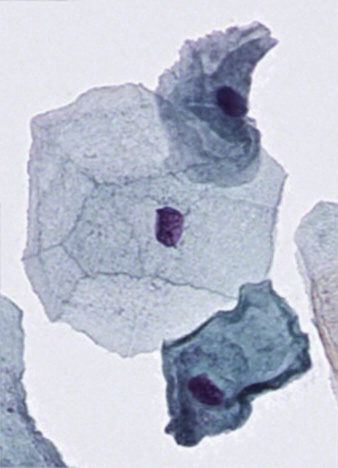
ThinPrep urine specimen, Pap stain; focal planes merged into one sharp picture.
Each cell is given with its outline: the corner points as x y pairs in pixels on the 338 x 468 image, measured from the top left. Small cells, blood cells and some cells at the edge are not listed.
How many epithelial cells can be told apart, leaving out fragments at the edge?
Cells identified: 3 superficial squamous cells.
1. Superficial squamous cell: [259 22 247 26 232 26 197 40 189 40 181 46 176 65 166 70 159 80 155 107 171 144 167 167 184 173 199 184 234 188 248 181 263 153 261 134 255 120 249 116 249 94 255 66 275 46 275 40 268 29]
2. Superficial squamous cell: [141 84 89 89 69 106 35 115 29 122 31 150 27 163 29 205 27 244 23 252 25 274 49 320 67 322 69 326 88 335 96 344 126 358 153 352 168 341 183 337 215 310 237 301 247 286 261 284 269 279 277 242 279 207 287 177 281 166 261 148 261 136 255 122 234 118 215 108 197 112 179 102 162 98]
3. Superficial squamous cell: [269 280 245 285 234 307 213 313 192 333 169 338 163 343 161 355 163 375 167 382 169 410 167 431 180 445 197 446 207 436 237 430 251 415 256 397 289 386 311 369 313 364 309 355 309 336 300 328 293 309 279 296]